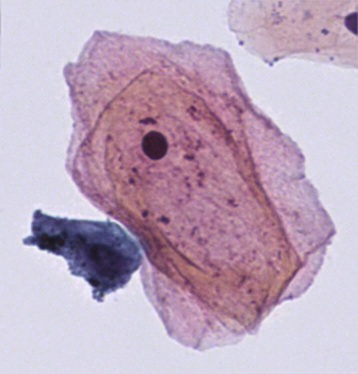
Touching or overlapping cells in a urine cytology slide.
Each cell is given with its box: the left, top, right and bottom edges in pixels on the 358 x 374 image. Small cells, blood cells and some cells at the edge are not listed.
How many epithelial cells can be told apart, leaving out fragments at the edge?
2 superficial squamous cells.
Superficial squamous cells: left=63, top=31, right=335, bottom=351; left=24, top=211, right=143, bottom=301